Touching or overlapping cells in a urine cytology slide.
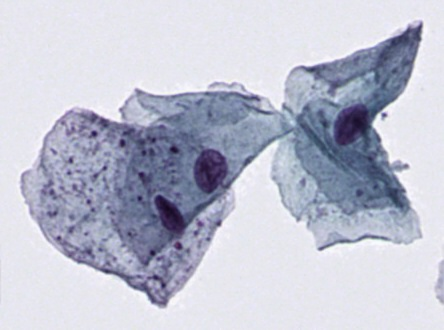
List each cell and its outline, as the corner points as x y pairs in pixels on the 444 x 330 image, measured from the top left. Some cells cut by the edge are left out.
- [422 23 416 19 395 37 338 61 294 68 286 79 282 111 291 127 310 132 323 150 336 159 332 140 334 129 337 127 347 133 360 133 369 128 375 114 393 102 408 85 422 38]: superficial squamous cell
- [290 121 278 113 268 99 250 95 238 83 216 83 203 93 154 95 141 89 135 90 120 108 120 125 124 130 128 149 128 169 120 190 127 235 140 243 148 227 166 235 180 234 206 205 229 190 238 175 271 142 285 136 291 127]: superficial squamous cell
- [289 120 288 129 272 157 270 172 278 186 282 204 291 216 309 228 318 248 328 249 342 243 358 243 368 239 408 245 421 237 422 228 418 215 412 209 404 187 396 176 397 171 403 170 404 163 391 165 381 138 365 115 357 111 341 111 330 103 320 101 304 108]: superficial squamous cell
- [74 107 64 113 47 132 35 165 20 178 20 189 30 215 46 239 59 252 73 261 122 278 135 289 144 291 153 304 165 307 190 280 214 241 216 231 234 208 236 198 230 188 232 178 228 163 210 147 200 145 191 136 172 126 160 124 139 127 126 121 110 121 84 107]: superficial squamous cell
4 superficial squamous cells.